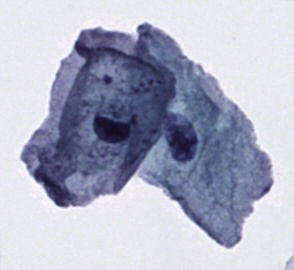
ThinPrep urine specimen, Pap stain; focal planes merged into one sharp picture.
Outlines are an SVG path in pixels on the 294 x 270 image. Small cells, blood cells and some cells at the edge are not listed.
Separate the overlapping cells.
2 superficial squamous cells.
Superficial squamous cell at d="M121 31L94 27L80 33L73 51L64 58L55 77L49 117L31 136L21 153V160L34 180L60 207H85L103 195H114L122 190L150 148L159 141L163 119L173 100V78L164 66L143 52L135 37Z"
Superficial squamous cell at d="M141 23L135 47L123 59L119 127L125 144L127 164L143 181L159 187L167 197L177 202L211 239L226 249H233L241 241L244 221L273 184V163L259 147L253 123L238 106L227 99L214 78L201 65L188 59L173 37L148 23Z"